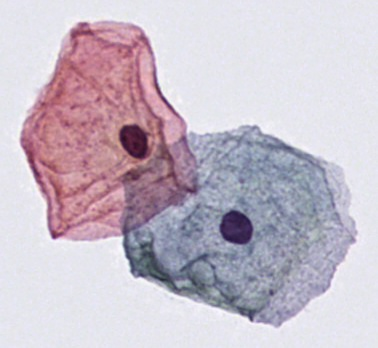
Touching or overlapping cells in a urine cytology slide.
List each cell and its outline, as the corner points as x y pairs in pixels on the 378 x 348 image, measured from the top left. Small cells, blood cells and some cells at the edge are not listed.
Superficial squamous cell at [129 22 80 22 70 29 61 42 53 75 38 91 34 104 25 116 21 128 21 147 37 188 47 202 47 228 55 240 96 242 117 238 125 232 147 225 161 212 179 205 197 183 198 162 189 143 187 124 161 96 157 84 157 64 151 44 144 32]
Superficial squamous cell at [131 174 127 182 127 204 123 214 123 247 133 275 178 296 223 308 253 322 281 326 301 311 307 302 326 292 331 286 337 266 357 238 357 226 349 214 351 195 345 176 338 165 293 148 279 138 263 133 256 126 239 126 227 132 191 134 173 143 162 155]
Cells identified: 2 superficial squamous cells.